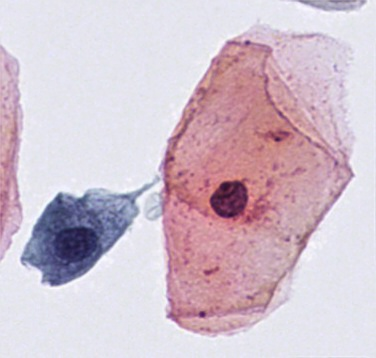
Touching or overlapping cells in a urine cytology slide.
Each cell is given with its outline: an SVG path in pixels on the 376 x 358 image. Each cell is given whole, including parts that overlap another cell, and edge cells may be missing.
- d="M336 38L324 33H287L267 25H256L242 35L234 36L219 49L207 72L196 85L176 128L168 137L160 163L162 188L158 195L166 254V313L169 320L184 330L210 337L235 335L250 329L289 300L293 275L304 247L336 199L352 181L354 172L350 167V155L354 147V135L348 123L346 90L352 49Z": superficial squamous epithelial cell
- d="M133 195L112 193L106 189H90L80 197L68 193L58 194L35 223L29 243L22 253V264L38 269L42 274L43 282L51 287L82 277L122 237L135 219L138 202Z": superficial squamous epithelial cell
Cells identified: 2 superficial squamous cells.